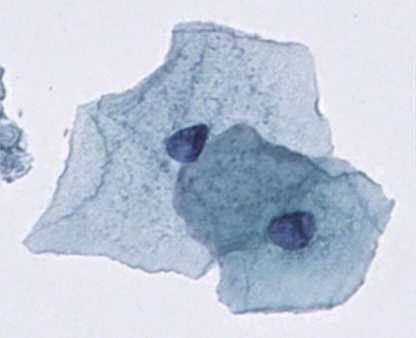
ThinPrep urine specimen, Pap stain; focal planes merged into one sharp picture.
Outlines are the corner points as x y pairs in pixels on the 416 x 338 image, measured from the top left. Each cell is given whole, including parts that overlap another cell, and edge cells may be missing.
1. Superficial squamous epithelial cell: [311 53 301 43 271 41 212 21 178 23 172 31 167 59 159 69 124 93 104 95 94 103 78 107 68 137 68 159 48 209 26 237 25 246 36 253 102 255 149 273 172 271 192 279 200 279 209 273 216 261 228 253 250 249 262 242 276 221 293 213 310 189 326 182 334 173 332 135 328 121 318 111 316 67]
2. Superficial squamous epithelial cell: [216 134 183 167 174 192 174 205 190 233 202 241 219 261 220 278 216 294 232 313 238 315 310 313 332 309 347 302 364 283 369 265 378 251 378 240 386 229 394 208 381 187 342 159 308 159 292 149 271 142 248 125 233 125]
In this view: 2 superficial squamous cells.